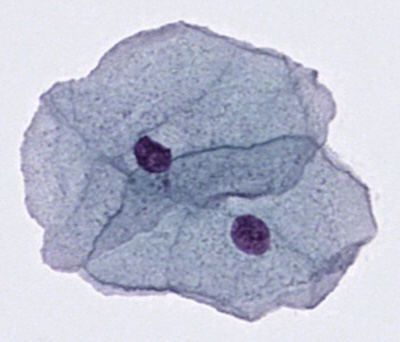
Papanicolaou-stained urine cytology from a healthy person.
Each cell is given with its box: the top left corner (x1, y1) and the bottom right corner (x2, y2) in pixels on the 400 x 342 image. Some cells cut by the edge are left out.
Superficial squamous cells: x1=20, y1=21, x2=336, y2=273; x1=78, y1=137, x2=378, y2=321
Cells identified: 2 superficial squamous cells.